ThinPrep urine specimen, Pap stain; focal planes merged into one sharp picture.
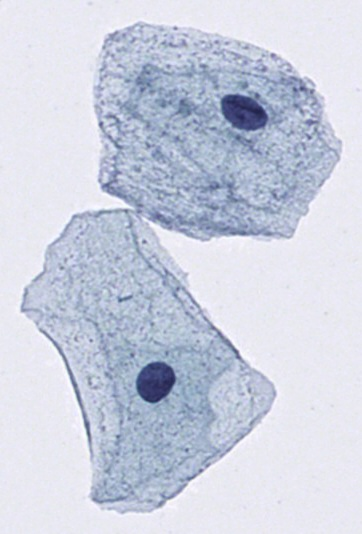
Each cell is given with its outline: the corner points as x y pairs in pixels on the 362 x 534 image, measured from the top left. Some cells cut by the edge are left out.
1. Superficial squamous cell: [104 38 93 83 93 109 101 135 97 175 101 189 133 207 145 219 195 239 227 235 289 239 341 156 341 143 325 117 323 97 314 83 297 73 288 61 271 51 216 33 203 33 188 27 137 23]
2. Superficial squamous cell: [85 211 76 214 59 238 47 247 45 266 23 292 21 311 53 343 69 373 83 413 89 442 89 495 92 501 115 513 148 513 161 508 169 499 180 494 188 482 255 429 275 401 275 389 263 373 245 361 235 345 201 309 189 291 186 275 166 252 152 226 131 209 117 207]
Cells identified: 2 superficial squamous cells.